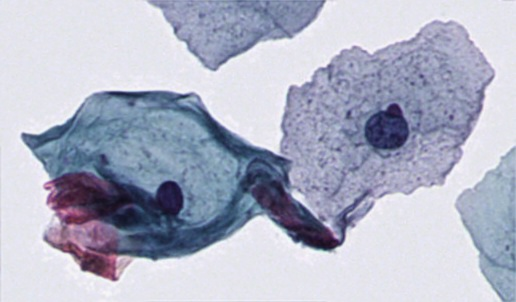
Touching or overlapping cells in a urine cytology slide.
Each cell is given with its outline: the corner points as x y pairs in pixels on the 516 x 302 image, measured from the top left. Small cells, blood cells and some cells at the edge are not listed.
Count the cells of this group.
3 superficial squamous cells.
- [463 26 455 21 433 21 413 39 388 45 376 53 350 47 340 51 326 67 318 69 308 83 293 85 288 89 280 145 284 182 316 219 339 231 346 231 368 213 377 197 388 193 410 193 422 187 442 185 451 169 460 163 462 145 478 121 484 103 484 91 494 78 493 69 479 48 470 41]: superficial squamous cell
- [24 134 23 141 49 173 47 192 65 198 76 214 114 227 118 231 123 246 133 257 146 259 186 257 233 235 263 211 269 193 274 188 282 186 288 168 286 159 255 147 240 135 222 127 209 114 202 97 195 92 96 93 90 95 78 113 63 124 40 133]: superficial squamous cell
- [42 183 47 208 41 232 42 242 51 249 70 255 83 272 99 281 116 281 123 264 133 254 145 253 169 244 179 234 187 219 152 190 113 183 97 176 62 174 48 177]: superficial squamous cell